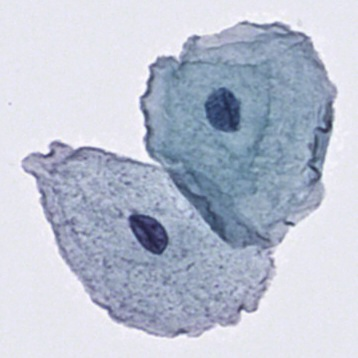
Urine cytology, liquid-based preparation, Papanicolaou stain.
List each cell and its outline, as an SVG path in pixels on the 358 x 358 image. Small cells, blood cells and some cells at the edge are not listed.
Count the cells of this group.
Cells identified: 2 superficial squamous cells.
1. Superficial squamous cell: d="M247 21L231 26L221 33L189 37L178 58L164 55L152 63L147 88L139 99L145 123L143 143L146 152L166 169L177 189L187 197L219 238L234 247L273 249L280 244L288 229L313 213L325 197L321 174L325 152L333 132V104L337 89L330 82L325 65L308 36L291 30L283 23L259 25Z"
2. Superficial squamous cell: d="M23 159L24 170L37 181L41 207L55 233L63 261L80 279L92 300L105 309L115 323L158 337H199L214 327L236 325L243 314L258 309L276 275L277 267L273 259L275 242L261 235L205 176L183 165L162 167L95 147L72 149L63 143L54 144L47 153H31Z"